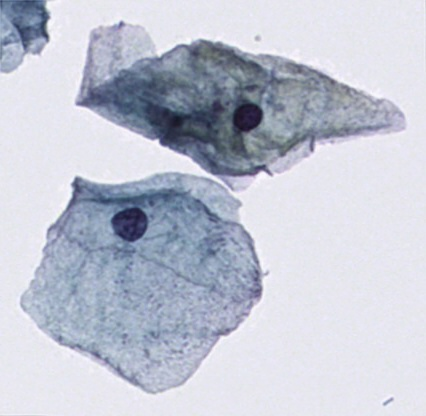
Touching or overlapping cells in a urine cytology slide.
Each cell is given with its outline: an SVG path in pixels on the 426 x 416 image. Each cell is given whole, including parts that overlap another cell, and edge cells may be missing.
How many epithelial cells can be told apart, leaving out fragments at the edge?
In this view: 2 superficial squamous cells.
1. Superficial squamous epithelial cell: d="M76 94L78 107L191 159L205 174L223 182L233 192L244 188L262 172L271 175L285 171L322 142L403 130L408 125V115L389 100L364 92L284 55L251 52L219 39H195L189 46H178L160 56L145 27L126 22L104 24L91 32L85 74Z"
2. Superficial squamous epithelial cell: d="M75 178L68 206L47 230L43 257L28 290L21 298L22 308L39 328L56 342L105 366L115 376L144 392L160 394L169 388L185 384L218 339L231 334L262 298L261 265L253 238L240 224V202L221 184L197 174L162 172L121 184H100Z"